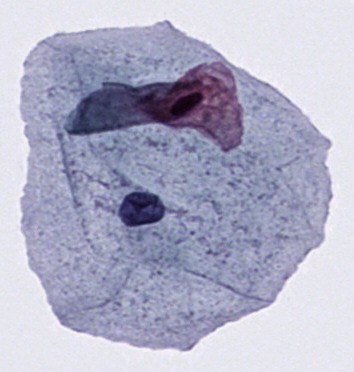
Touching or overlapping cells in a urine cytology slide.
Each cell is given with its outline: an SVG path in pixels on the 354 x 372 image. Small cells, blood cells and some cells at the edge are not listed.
- d="M245 134L244 111L235 92V79L221 64L203 65L173 84L126 87L105 83L79 106L65 126L70 135L99 134L139 125H161L171 130H193L213 139L224 152L241 148Z": superficial squamous epithelial cell
- d="M41 40L28 55L21 86V114L27 121L26 132L32 146L28 186L21 204V232L28 244L29 268L43 285L54 316L72 332L137 348L189 352L208 337L248 318L264 314L282 297L292 274L305 256L324 246L328 208L333 198L332 174L328 170L333 142L282 92L229 65L210 46L180 32L169 18L147 28L70 32Z": superficial squamous epithelial cell
Cells identified: 2 superficial squamous cells.